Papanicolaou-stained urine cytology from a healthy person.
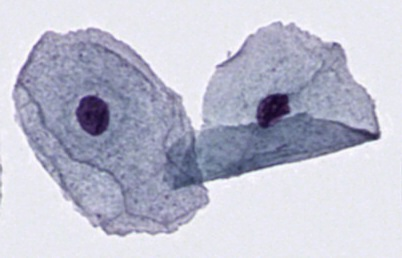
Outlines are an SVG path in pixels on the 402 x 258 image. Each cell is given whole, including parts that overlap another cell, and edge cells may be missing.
Superficial squamous cell at d="M343 48L337 43L322 41L295 25L278 21L249 36L236 56L213 71L201 109L205 127L196 136L179 141L170 148L167 157V179L175 185L227 179L273 165L325 157L361 143L375 141L379 136V125L374 103L366 90L352 77L347 68V57Z"
Superficial squamous cell at d="M46 32L29 53L13 91L15 117L39 163L77 211L95 227H101L111 235H156L177 231L209 203V193L201 181L195 153V131L182 98L164 84L133 49L103 30L89 27L68 33Z"
Cells identified: 2 superficial squamous cells.